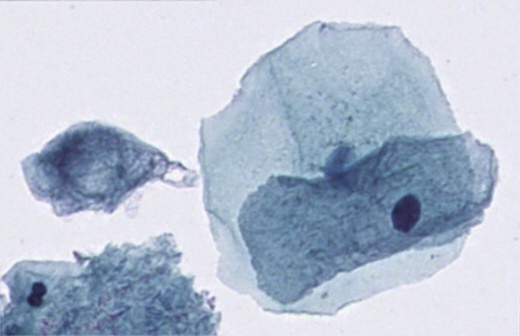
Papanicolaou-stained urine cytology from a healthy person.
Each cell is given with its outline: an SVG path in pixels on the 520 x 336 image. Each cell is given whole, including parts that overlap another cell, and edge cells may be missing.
Superficial squamous cell at d="M387 22L334 24L317 20L309 23L299 34L258 61L242 76L238 93L218 113L204 114L199 120V154L206 217L213 241L219 250L217 280L270 312L292 313L311 320L334 316L371 296L432 275L463 256L461 254L476 196L474 158L430 52L404 37L397 27Z"
Superficial squamous cell at d="M22 164L24 178L34 198L51 205L58 215L69 216L82 210L113 211L140 186L162 178L167 169L168 158L159 149L126 130L102 122H79L55 136L37 154L27 156Z"
Superficial squamous cell at d="M497 154L488 143L469 132L427 136L398 135L376 142L362 160L344 173L304 178L271 176L243 203L236 214L262 292L277 305L289 307L337 274H345L433 242L457 240L477 233L497 198L501 175Z"
Cells identified: 3 superficial squamous cells.